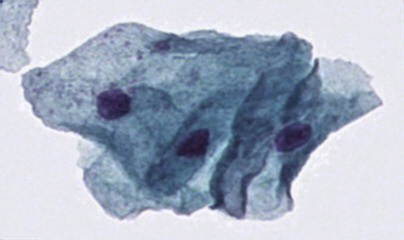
ThinPrep urine specimen, Pap stain; focal planes merged into one sharp picture.
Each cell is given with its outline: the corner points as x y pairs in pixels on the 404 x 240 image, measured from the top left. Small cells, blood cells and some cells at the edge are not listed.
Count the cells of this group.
4 superficial squamous cells.
- [19 79 25 93 26 107 43 131 52 136 73 137 92 145 119 150 238 81 249 64 250 56 247 49 238 44 199 41 172 32 144 28 134 22 121 22 104 29 55 63 36 71 25 72]: superficial squamous epithelial cell
- [364 70 346 60 320 58 305 66 286 68 264 76 238 109 234 120 233 138 218 156 212 170 212 206 238 220 276 220 292 211 292 183 314 150 333 133 382 104]: superficial squamous epithelial cell
- [253 88 236 85 222 89 191 110 179 131 154 159 144 177 143 191 149 199 167 199 177 195 174 193 207 169 225 151 234 135 236 113]: superficial squamous epithelial cell
- [152 82 133 80 120 83 93 108 80 132 76 163 84 173 99 210 111 221 129 221 150 208 173 212 185 209 212 162 213 145 204 122]: superficial squamous epithelial cell